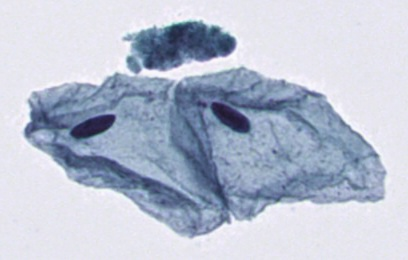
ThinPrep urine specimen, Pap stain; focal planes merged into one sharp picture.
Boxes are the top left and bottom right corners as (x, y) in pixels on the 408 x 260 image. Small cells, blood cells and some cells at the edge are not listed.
- (128, 20), (236, 70): superficial squamous epithelial cell
- (24, 74), (230, 238): superficial squamous epithelial cell
- (170, 68), (386, 220): superficial squamous epithelial cell
3 superficial squamous cells.